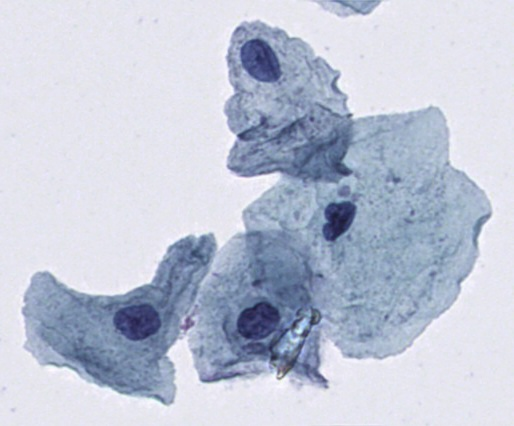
Urine cytology, liquid-based preparation, Papanicolaou stain.
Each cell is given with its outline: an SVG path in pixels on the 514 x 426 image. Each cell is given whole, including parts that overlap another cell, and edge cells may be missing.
Superficial squamous epithelial cell at d="M241 23L231 38L227 53L229 79L235 92L225 105V117L231 131L237 135V141L227 159V166L240 177L282 173L303 181L333 180L340 175L345 166L353 138L349 101L337 85L339 71L317 57L302 39L259 21Z"
Superficial squamous epithelial cell at d="M437 107L363 119H330L318 123L311 136L285 161L281 171L283 177L243 211L242 220L249 242L251 270L258 287L281 305H311L319 316V327L326 338L351 359H384L406 350L430 321L451 307L479 255V231L490 218L491 203L485 193L465 173L449 165V130L444 116Z"
Superficial squamous epithelial cell at d="M299 236L281 229L246 231L227 241L213 257L209 270L196 289L194 303L181 315V327L200 380L205 383H218L227 379H257L265 373L285 377L292 372L301 357L319 349L323 333L321 315L311 296L313 256L309 245Z"
Superficial squamous epithelial cell at d="M217 240L213 235L184 237L168 251L152 284L115 297H98L77 292L48 272L39 271L34 275L23 298V315L27 325L26 346L43 365L69 367L85 380L131 397H151L170 405L174 402L177 391L175 367L168 353L191 325L198 285L209 273L217 251Z"
Cells identified: 4 superficial squamous cells.